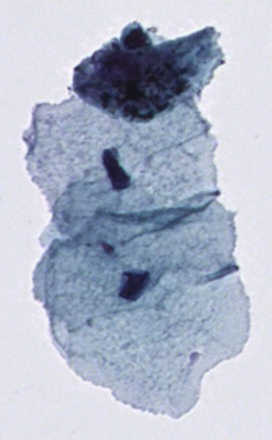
Touching or overlapping cells in a urine cytology slide.
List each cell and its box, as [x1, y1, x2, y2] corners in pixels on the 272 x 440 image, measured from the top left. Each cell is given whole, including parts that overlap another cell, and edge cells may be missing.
1. Superficial squamous epithelial cell: [105, 23, 224, 109]
2. Superficial squamous epithelial cell: [72, 42, 179, 124]
3. Superficial squamous epithelial cell: [26, 77, 220, 250]
4. Superficial squamous epithelial cell: [32, 198, 250, 418]
Cells identified: 4 superficial squamous cells.